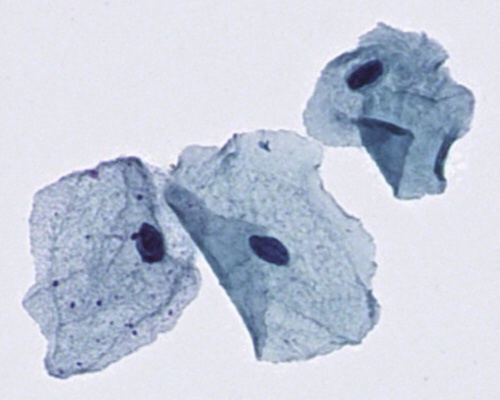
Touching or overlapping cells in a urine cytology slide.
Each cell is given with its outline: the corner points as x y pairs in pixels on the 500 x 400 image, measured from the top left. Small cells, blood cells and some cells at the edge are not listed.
1. Superficial squamous cell: [380 24 366 32 354 50 336 57 323 67 302 114 304 128 310 136 325 146 366 148 394 189 394 196 400 200 417 200 422 196 441 194 448 187 444 164 450 146 467 132 472 123 473 95 453 81 446 67 446 51 441 45 421 32 404 32]
2. Superficial squamous cell: [184 149 176 162 172 178 162 187 162 199 201 250 250 330 256 360 302 362 329 354 344 346 356 346 376 326 381 313 372 292 372 280 376 274 374 240 359 219 345 213 336 204 322 183 320 168 324 159 324 148 316 141 295 132 255 130 233 135 220 148 193 145]
3. Superficial squamous cell: [138 159 119 156 106 160 95 168 80 169 45 187 35 197 31 218 35 283 23 293 20 301 40 331 44 343 45 370 54 379 96 372 105 364 149 344 159 332 170 329 182 308 196 298 200 290 202 278 194 269 192 261 209 231 208 211 197 194 184 189 157 168]
Cells identified: 3 superficial squamous cells.